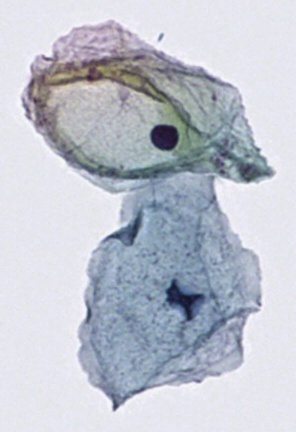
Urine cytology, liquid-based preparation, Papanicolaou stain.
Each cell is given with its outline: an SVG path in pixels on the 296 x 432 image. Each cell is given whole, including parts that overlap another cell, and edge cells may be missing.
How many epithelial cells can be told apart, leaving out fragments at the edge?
In this view: 2 superficial squamous cells.
1. Superficial squamous epithelial cell: d="M32 64V79L22 93V105L26 116L55 153L87 181L112 194H130L154 187L180 174H196L210 178L220 176L240 184L268 180L276 174L256 147L242 98L233 85L214 77L199 66L184 64L154 50L114 20L77 27L55 42L51 58H40Z"
2. Superficial squamous epithelial cell: d="M209 172L171 170L128 192L122 200L121 227L103 239L92 252L86 266L88 285L84 292L87 313L78 330V360L89 382L102 390L115 408H120L125 401L142 390L200 382L231 372L244 360L242 336L245 322L262 307V271L257 255L240 244L217 204L214 178Z"